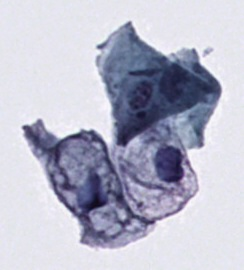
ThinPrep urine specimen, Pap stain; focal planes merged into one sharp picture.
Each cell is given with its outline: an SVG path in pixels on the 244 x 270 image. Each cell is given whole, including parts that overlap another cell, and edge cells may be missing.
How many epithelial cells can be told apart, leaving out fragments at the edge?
Cells identified: 4 superficial squamous cells.
- d="M131 23L116 29L101 45L96 55L98 73L112 105L114 143L132 140L164 118L186 111L190 105L184 92L180 69L170 59L143 42Z": superficial squamous epithelial cell
- d="M159 53L148 60L139 71L149 128L166 146L202 149L204 135L220 101V87L192 46Z": superficial squamous epithelial cell
- d="M164 113H158L136 135L116 137L108 149V159L120 177L127 205L135 214L151 223L180 212L198 191L196 171L184 143L180 141L174 128L173 119Z": superficial squamous epithelial cell
- d="M22 128L26 141L44 167V173L54 193L76 215L80 225V239L84 244L98 249H120L152 231L154 222L140 215L132 205L126 184L114 167L110 149L100 134L95 131H82L60 139L54 137L40 121H33Z": superficial squamous epithelial cell